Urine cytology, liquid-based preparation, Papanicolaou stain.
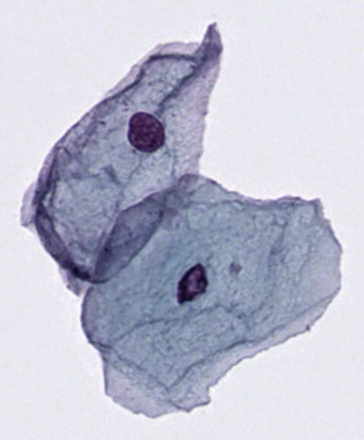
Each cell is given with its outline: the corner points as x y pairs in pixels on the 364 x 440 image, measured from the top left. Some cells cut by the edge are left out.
1. Superficial squamous epithelial cell: [218 26 210 27 200 42 165 42 149 51 54 144 45 158 38 178 25 192 20 221 24 226 33 228 48 254 59 264 62 280 75 293 84 294 92 285 111 279 136 256 166 220 192 200 201 178 200 161 204 152 202 142 210 95 220 72 222 36]
2. Superficial squamous epithelial cell: [321 201 303 200 298 196 256 200 228 191 206 176 191 174 127 207 119 216 98 254 96 278 83 295 80 311 82 330 91 345 101 354 104 363 104 389 109 397 128 411 151 418 202 408 210 402 211 388 234 365 310 330 328 304 336 298 342 284 342 246 324 215]
In this view: 2 superficial squamous cells.